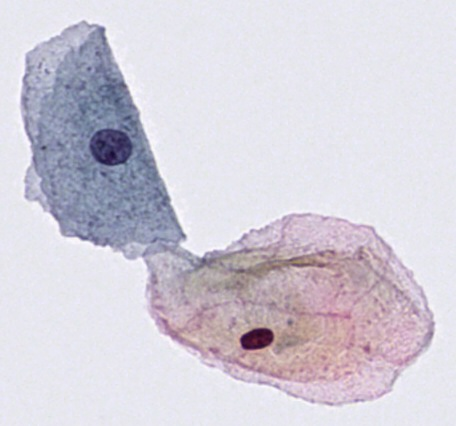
Touching or overlapping cells in a urine cytology slide.
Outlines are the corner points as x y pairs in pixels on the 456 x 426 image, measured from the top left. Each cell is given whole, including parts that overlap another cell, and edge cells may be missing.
1. Superficial squamous epithelial cell: [28 51 24 59 20 97 24 129 32 145 32 164 26 175 25 197 33 203 40 203 54 217 63 236 84 240 100 247 110 247 128 259 141 259 181 246 184 231 168 199 166 185 160 177 140 115 114 61 103 27 94 23 78 22]
2. Superficial squamous epithelial cell: [145 252 144 261 148 270 146 304 151 317 164 335 196 355 207 367 224 371 238 381 270 385 288 397 315 405 341 407 350 403 373 401 384 396 392 389 399 374 424 355 434 337 436 321 421 287 387 242 368 225 357 225 337 217 294 213 260 229 254 229 222 251 211 251 204 256 197 257 176 245 158 245]
2 superficial squamous cells.